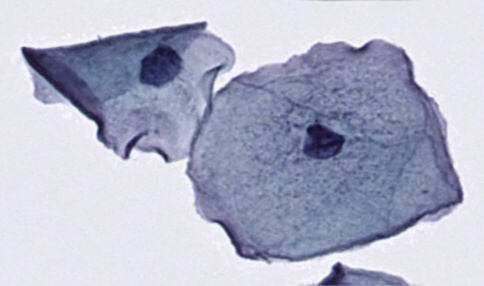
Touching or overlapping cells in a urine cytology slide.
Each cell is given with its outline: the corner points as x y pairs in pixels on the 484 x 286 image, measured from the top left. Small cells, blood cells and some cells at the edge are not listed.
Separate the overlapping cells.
In this view: 2 superficial squamous cells.
Superficial squamous cell at [236 57 232 48 212 34 206 23 185 23 103 37 82 45 22 50 24 60 34 77 34 96 40 103 54 105 66 101 98 123 99 141 122 158 134 151 158 153 167 161 182 161 192 153 208 121 216 79 229 70]
Superficial squamous cell at [403 50 381 39 368 41 361 48 354 48 347 43 320 43 304 55 297 55 286 63 271 63 238 75 228 85 214 92 208 111 192 139 186 169 194 185 194 203 199 215 212 223 218 223 240 256 258 261 307 261 328 253 355 251 379 239 397 235 422 221 438 221 461 203 462 185 452 165 446 141 448 130 443 115 430 95 414 81 414 66]